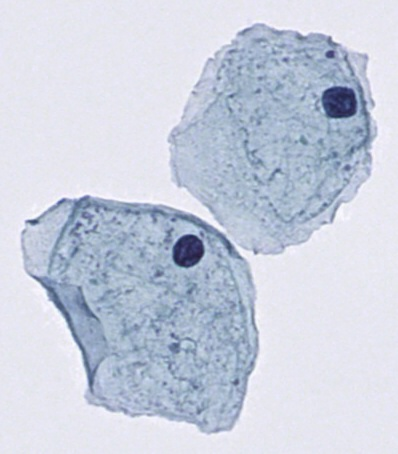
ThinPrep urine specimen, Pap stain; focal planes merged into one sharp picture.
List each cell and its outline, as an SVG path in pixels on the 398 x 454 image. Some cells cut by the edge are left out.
- d="M258 23L236 34L203 67V73L185 105L183 119L169 134V168L175 185L189 191L238 246L259 255H277L285 247L307 240L322 225L331 223L337 208L355 197L357 189L371 173V145L377 127L371 114L373 99L367 82L369 62L365 53L349 51L325 34L279 31Z": superficial squamous cell
- d="M29 220L21 235L25 269L44 286L51 303L59 309L69 325L83 355L87 371L85 397L90 404L133 417L150 415L191 423L204 433H222L233 429L243 409L249 375L259 355V335L253 316L257 293L251 269L235 245L222 232L192 213L157 203H125L95 197H82L77 201L64 199Z": superficial squamous cell
2 superficial squamous cells.